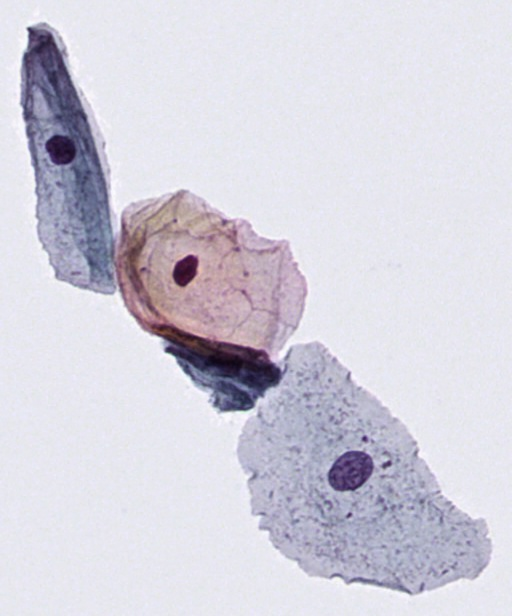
Papanicolaou-stained urine cytology from a healthy person.
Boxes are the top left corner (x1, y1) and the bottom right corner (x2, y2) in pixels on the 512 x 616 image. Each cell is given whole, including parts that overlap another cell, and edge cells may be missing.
Superficial squamous cells: x1=20, y1=22, x2=138, y2=294; x1=114, y1=190, x2=308, y2=358; x1=163, y1=332, x2=282, y2=396; x1=236, y1=342, x2=492, y2=594
4 superficial squamous cells.